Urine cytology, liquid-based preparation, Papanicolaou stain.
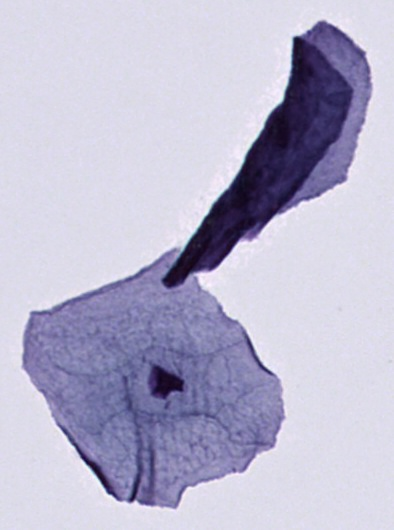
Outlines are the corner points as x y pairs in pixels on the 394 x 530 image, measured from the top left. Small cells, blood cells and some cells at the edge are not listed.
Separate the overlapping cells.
Cells identified: 2 superficial squamous cells.
1. Superficial squamous epithelial cell: [334 25 319 21 308 33 293 39 291 73 285 97 266 119 265 127 248 151 237 178 217 199 186 245 177 264 178 274 189 275 215 268 234 244 241 239 254 237 273 215 289 209 299 201 317 197 345 181 357 148 373 87 365 51]
2. Superficial squamous epithelial cell: [161 257 153 265 127 279 103 285 52 309 31 313 23 338 23 366 33 385 49 403 49 409 59 429 65 433 111 497 125 503 139 501 152 507 174 508 180 503 187 487 229 473 239 473 248 467 255 455 273 448 285 417 280 379 259 360 244 327 228 316 219 301 202 287 196 276 185 271 171 258]